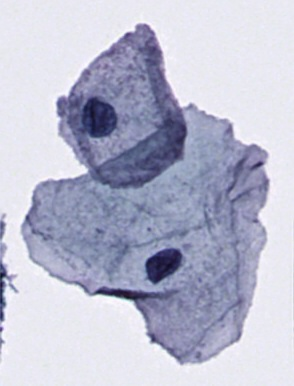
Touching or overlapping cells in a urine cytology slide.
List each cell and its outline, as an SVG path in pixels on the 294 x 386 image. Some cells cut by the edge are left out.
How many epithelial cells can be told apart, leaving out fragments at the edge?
In this view: 2 superficial squamous cells.
1. Superficial squamous epithelial cell: d="M143 23L95 57L77 79L75 87L67 95L59 97L55 106L59 114L58 133L62 140L71 147L95 179L115 189H137L165 172L181 157L187 135L183 111L165 78V64L158 39L150 26Z"
2. Superficial squamous epithelial cell: d="M189 105L171 117L149 139L105 161L86 175L41 181L33 193L31 207L21 226V233L34 263L64 283L79 285L89 294L114 295L130 299L145 318L149 339L170 352L181 364L196 365L209 360L235 343L243 333L244 321L255 295L259 257L267 242V231L259 220V213L269 195V179L265 173V163L269 156L256 145L239 142L227 119L213 117L199 107Z"